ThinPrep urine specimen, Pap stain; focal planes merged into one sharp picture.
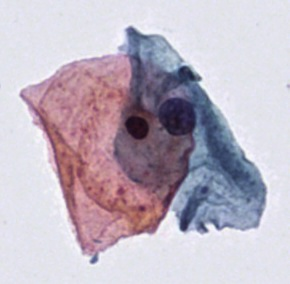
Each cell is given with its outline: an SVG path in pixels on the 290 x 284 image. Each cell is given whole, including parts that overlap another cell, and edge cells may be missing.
1. Superficial squamous cell: d="M126 29L121 52L129 66L131 83L119 111L113 143L116 164L126 177L147 190L161 206L173 209L175 222L182 232L205 234L211 230L225 228L255 229L259 226L267 204V188L254 163L238 146L227 118L199 86L196 70L181 60L163 36L145 34L134 27Z"
2. Superficial squamous cell: d="M135 55L114 54L72 61L51 77L22 89L19 93L45 139L50 163L64 190L67 210L81 252L88 257L108 251L116 241L124 237L153 234L158 229L186 179L189 169L188 158L195 148L192 106L183 83L155 63Z"
In this view: 2 superficial squamous cells.